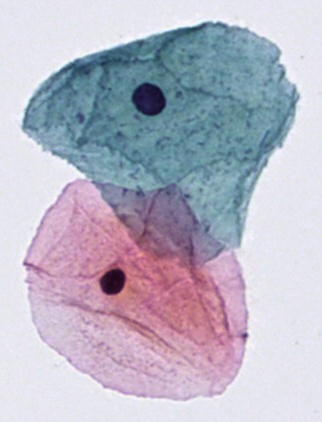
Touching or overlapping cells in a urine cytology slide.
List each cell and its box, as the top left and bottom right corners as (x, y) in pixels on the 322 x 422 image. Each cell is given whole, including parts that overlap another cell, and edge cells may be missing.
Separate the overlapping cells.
In this view: 2 superficial squamous cells.
1. Superficial squamous cell: (21, 23), (299, 265)
2. Superficial squamous cell: (23, 179), (249, 401)